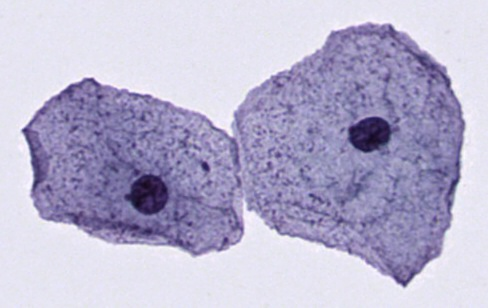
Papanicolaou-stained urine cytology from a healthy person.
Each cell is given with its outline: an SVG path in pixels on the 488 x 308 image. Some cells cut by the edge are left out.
- d="M368 22L334 31L318 52L308 55L290 69L268 78L248 92L235 111L232 121L236 169L247 206L274 231L283 236H294L348 252L366 260L373 268L406 286L430 260L442 252L444 236L452 222L454 192L462 171L460 151L465 125L460 102L450 88L449 76L443 65L425 53L408 34L397 31L392 24Z": superficial squamous cell
- d="M25 127L24 136L30 148L34 170L30 196L38 214L45 220L74 224L88 235L111 244L176 246L194 256L220 252L242 240L244 186L239 150L228 133L214 126L200 112L186 110L148 94H136L104 86L93 78H87L52 97L34 114Z": superficial squamous cell
In this view: 2 superficial squamous cells.